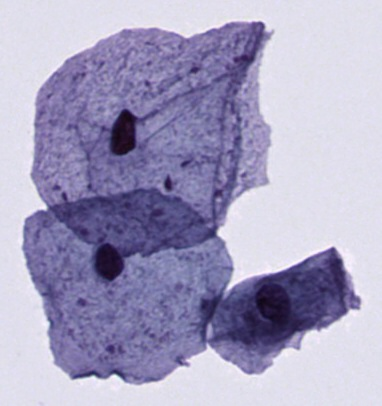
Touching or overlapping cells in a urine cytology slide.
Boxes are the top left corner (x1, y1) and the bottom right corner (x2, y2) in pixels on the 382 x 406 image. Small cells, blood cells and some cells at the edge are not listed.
Superficial squamous epithelial cell at x1=31, y1=21, x2=271, y2=255
Superficial squamous epithelial cell at x1=23, y1=187, x2=233, y2=385
Superficial squamous epithelial cell at x1=207, y1=249, x2=359, y2=375
Cells identified: 3 superficial squamous cells.